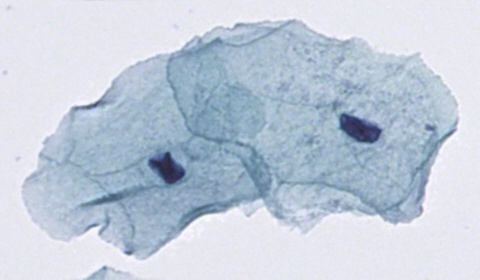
Papanicolaou-stained urine cytology from a healthy person.
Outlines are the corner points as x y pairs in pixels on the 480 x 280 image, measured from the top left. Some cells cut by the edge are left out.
Superficial squamous cell at [168 57 168 88 190 132 207 141 241 146 244 150 246 170 273 217 284 225 304 232 326 215 336 212 372 214 394 224 406 224 416 220 424 209 424 192 434 158 458 127 458 106 454 96 418 55 378 54 361 38 328 38 317 34 298 20 244 22 230 28 214 28 192 39 182 50]
Superficial squamous cell at [262 102 252 91 226 78 194 51 183 50 170 56 154 56 124 71 96 103 78 106 66 112 58 130 40 151 37 169 26 179 22 188 22 200 32 220 56 240 72 240 95 228 102 240 114 244 124 254 145 260 198 217 227 212 236 206 252 210 268 196 274 184 274 176 264 156 252 145 266 123 266 112]
2 superficial squamous cells.